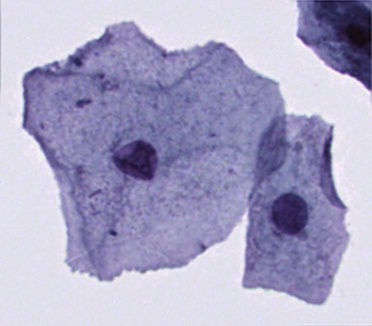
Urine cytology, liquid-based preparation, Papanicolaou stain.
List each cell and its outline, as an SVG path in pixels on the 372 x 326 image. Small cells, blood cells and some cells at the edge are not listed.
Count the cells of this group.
Cells identified: 2 superficial squamous cells.
Superficial squamous cell at d="M220 41H208L196 47L168 51L145 36L134 21H122L108 27L94 41L84 43L66 60L38 67L25 75L22 80V127L39 142L54 171L60 189L62 214L68 227L66 265L72 270L88 273L100 281H112L126 271L142 273L185 266L232 233L248 209L257 180L276 171L283 163L288 151V137L284 126L286 106L279 88L272 79L250 69L238 53Z"
Superficial squamous cell at d="M286 115L264 131L256 147L254 183L248 200L242 283L248 289H270L320 305L327 300L332 291L342 255L350 242L346 229L348 205L339 197L332 176L330 125L316 115Z"